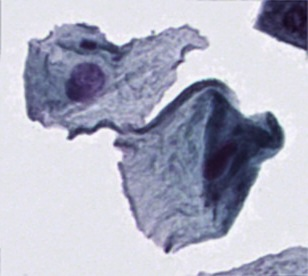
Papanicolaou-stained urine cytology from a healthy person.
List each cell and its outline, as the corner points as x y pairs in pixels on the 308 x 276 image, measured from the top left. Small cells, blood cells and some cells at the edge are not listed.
- [26 112 31 120 45 126 64 128 71 138 85 136 101 128 113 128 125 134 140 132 152 110 171 88 176 79 176 68 182 58 192 50 204 50 208 46 208 40 192 26 168 28 156 36 137 38 115 46 92 24 62 24 47 38 34 38 28 44 28 56 22 74]: superficial squamous epithelial cell
- [213 78 195 82 180 92 144 127 116 137 116 148 122 156 118 165 122 190 130 202 136 226 142 234 168 254 190 244 226 235 244 206 260 172 260 166 278 154 284 146 284 132 275 115 262 112 244 116 238 109 236 94 224 82]: superficial squamous epithelial cell
In this view: 2 superficial squamous cells.